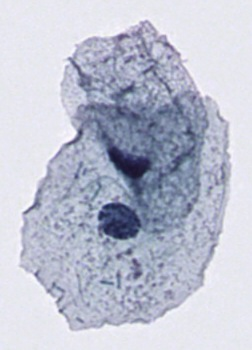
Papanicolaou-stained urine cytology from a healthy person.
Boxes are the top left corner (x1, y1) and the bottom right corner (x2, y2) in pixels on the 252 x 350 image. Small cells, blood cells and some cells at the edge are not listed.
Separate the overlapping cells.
2 superficial squamous cells.
1. Superficial squamous cell: x1=60, y1=21, x2=216, y2=227
2. Superficial squamous cell: x1=20, y1=95, x2=232, y2=331